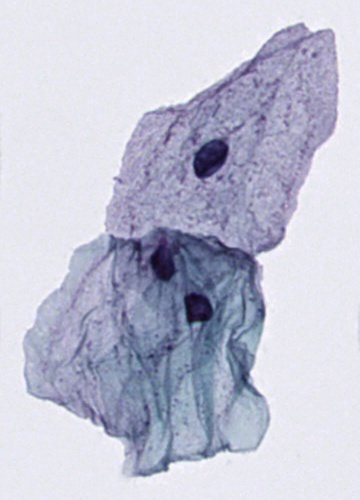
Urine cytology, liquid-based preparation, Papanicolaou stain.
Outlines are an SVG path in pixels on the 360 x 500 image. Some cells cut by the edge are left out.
1. Superficial squamous epithelial cell: d="M332 30L312 32L302 23L290 25L272 36L250 62L238 66L234 72L196 94L186 104L162 106L142 116L126 144L122 166L114 178V192L104 219L106 230L131 251L130 260L120 273V280L135 294L140 309L161 318H182L199 322L212 299L215 274L220 268L252 254L266 252L283 240L288 220L297 206L298 190L308 176L316 148L329 139L338 120V59L336 36Z"
2. Superficial squamous epithelial cell: d="M242 248L167 228L154 229L140 238H119L103 234L80 246L70 259L69 273L57 291L41 303L36 312V322L26 332L22 342L26 358L24 378L29 392L38 398L57 403L76 416L96 422L107 434L118 439L124 446L122 472L129 478L164 474L172 462L206 460L224 450L236 454L254 452L270 423L269 406L252 381V369L256 364V353L266 320V303L262 294V267L253 255Z"
2 superficial squamous cells.